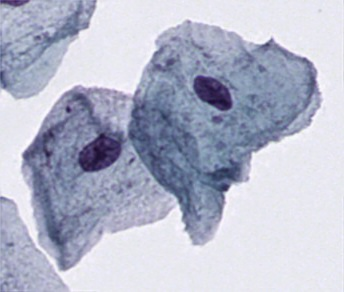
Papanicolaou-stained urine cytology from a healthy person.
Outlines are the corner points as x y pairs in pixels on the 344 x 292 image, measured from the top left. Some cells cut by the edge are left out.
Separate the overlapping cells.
2 superficial squamous cells.
1. Superficial squamous cell: [182 22 162 32 156 40 154 55 144 68 134 94 128 134 149 172 178 198 182 219 191 240 203 246 216 234 229 188 250 178 252 154 260 148 306 129 321 106 322 94 318 86 316 66 274 41 250 44 235 33 218 26]
2. Superficial squamous cell: [188 128 150 103 114 88 82 88 79 85 61 98 22 157 24 176 31 186 40 244 57 260 60 271 77 265 100 243 104 233 135 229 145 223 164 223 171 212 187 199 200 178 197 138]